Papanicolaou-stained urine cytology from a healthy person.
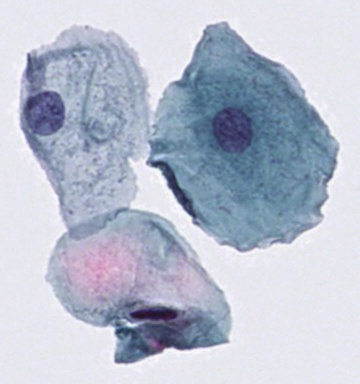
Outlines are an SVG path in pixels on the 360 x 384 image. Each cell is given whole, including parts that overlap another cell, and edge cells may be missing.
- d="M74 26L64 30L53 43L36 48L27 55L26 68L22 75L20 124L30 148L58 194L60 214L65 226L72 235L89 236L132 204L138 184L130 162L143 160L149 154L152 114L148 99V78L140 66L137 53L114 32H103L90 26Z": superficial squamous epithelial cell
- d="M216 22L205 28L184 76L168 84L162 93L154 114L148 162L164 174L169 188L183 209L218 243L242 252L266 248L272 244H288L321 222L322 204L328 196L326 186L338 164L339 143L320 114L311 107L304 96L303 88L290 70L256 53L226 22Z": superficial squamous epithelial cell
- d="M54 247L46 270V280L63 307L74 318L94 326H112L116 322L140 324L155 353L166 348L196 350L222 346L230 340L232 316L225 295L206 272L188 240L172 222L160 214L124 208L70 229Z": superficial squamous epithelial cell
- d="M105 321L116 329L114 359L118 364L148 360L166 350H216L230 343L204 310L160 304L143 297L117 303Z": superficial squamous epithelial cell
Cells identified: 4 superficial squamous cells.